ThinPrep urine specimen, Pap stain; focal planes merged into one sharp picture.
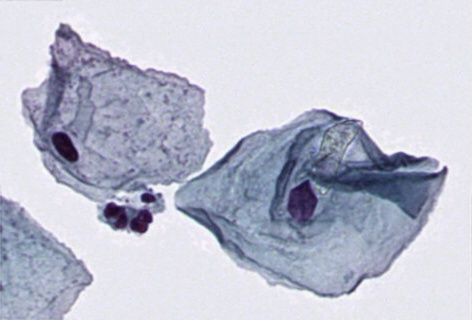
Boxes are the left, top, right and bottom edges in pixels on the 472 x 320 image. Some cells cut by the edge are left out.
Superficial squamous cells: left=22, top=24, right=212, bottom=202; left=174, top=110, right=446, bottom=298
Cells identified: 2 superficial squamous cells.